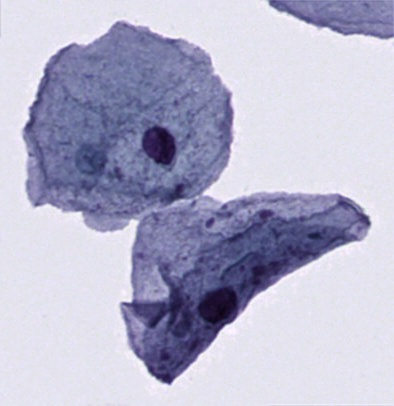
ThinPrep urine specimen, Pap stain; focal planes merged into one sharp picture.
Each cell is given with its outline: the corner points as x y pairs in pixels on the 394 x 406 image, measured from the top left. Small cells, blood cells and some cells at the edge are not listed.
- [193 43 183 39 165 38 149 28 118 21 97 40 88 45 73 43 57 51 47 61 37 97 29 109 29 120 23 127 23 139 27 147 25 189 33 205 54 205 61 211 80 213 87 227 94 231 120 231 133 219 147 216 157 209 164 209 174 202 199 196 219 179 231 157 233 143 231 94 215 75 208 54]: superficial squamous cell
- [364 210 343 195 278 191 254 193 227 203 221 203 207 195 199 195 149 214 137 227 131 251 133 297 127 305 137 321 149 326 158 335 151 347 141 349 134 344 130 326 131 346 158 380 170 383 213 341 221 329 238 318 257 293 280 280 283 275 319 259 327 252 363 240 371 227 371 221]: superficial squamous cell
- [123 298 122 309 129 317 139 354 160 386 172 388 170 381 192 365 208 337 211 321 201 301 195 298 157 301]: superficial squamous cell
In this view: 3 superficial squamous cells.